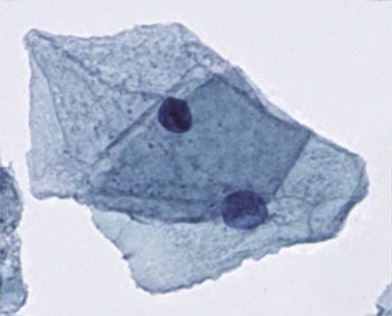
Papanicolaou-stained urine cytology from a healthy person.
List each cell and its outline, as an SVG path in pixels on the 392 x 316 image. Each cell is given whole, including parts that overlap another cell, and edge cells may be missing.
- d="M310 132L293 121L286 112L273 106L241 69L224 62L217 53L202 44L194 32L182 24L168 22L137 26L114 36L92 38L56 36L41 30H32L24 36V45L32 68V146L28 153L30 190L36 198H69L92 207L125 212L143 222H204L220 215L234 198H270L283 184Z": superficial squamous cell
- d="M366 163L354 152L316 135L282 111L262 104L251 88L243 86L234 75L229 74L203 83L182 100L164 101L150 118L118 141L110 154V164L94 179L86 194V203L92 207L94 226L123 253L130 275L137 286L150 294L161 296L189 290L202 282L216 280L224 273L237 269L242 262L272 255L286 246L302 242H323L336 237L350 210L366 197L370 190Z": superficial squamous cell
In this view: 2 superficial squamous cells.